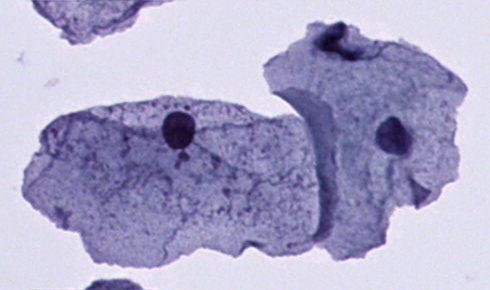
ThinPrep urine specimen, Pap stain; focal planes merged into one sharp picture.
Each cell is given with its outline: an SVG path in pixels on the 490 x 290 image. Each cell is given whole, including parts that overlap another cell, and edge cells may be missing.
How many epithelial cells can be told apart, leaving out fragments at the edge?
Cells identified: 2 superficial squamous cells.
Superficial squamous cell at d="M406 41H373L355 31L345 32L341 40L332 46L313 39H301L267 61L263 69V77L269 91L285 99L303 117L309 130L319 175V243L335 261L361 259L371 249L380 247L387 241L391 218L398 209H420L437 200L444 187L454 182L459 175L461 154L455 144L457 109L467 96V85L431 55Z"
Superficial squamous cell at d="M23 172L21 191L39 213L59 229L79 232L85 249L94 261L119 267H164L199 247L221 251L229 257H239L249 246L272 257H291L307 253L313 247L326 243L333 231L339 207V164L330 124L311 123L303 116L293 113L265 117L243 105L227 101H205L177 95H162L145 101L117 105H101L59 116L44 126L39 133L41 147Z"